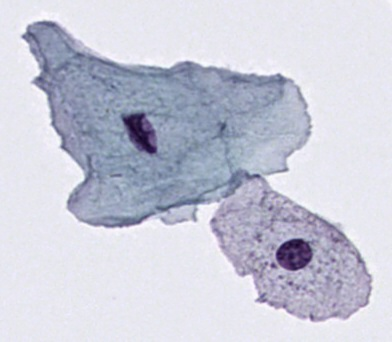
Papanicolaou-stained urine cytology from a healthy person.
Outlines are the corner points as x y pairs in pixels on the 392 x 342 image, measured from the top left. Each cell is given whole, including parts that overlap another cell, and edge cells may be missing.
1. Superficial squamous cell: [24 33 25 41 40 67 34 77 34 85 47 95 51 123 62 140 64 153 83 168 86 175 73 190 66 205 73 216 84 223 97 227 133 227 146 221 148 217 181 205 215 203 229 196 251 175 261 177 282 173 288 166 292 153 304 145 311 135 312 119 306 99 294 81 284 75 236 73 224 67 203 67 193 61 180 61 168 69 152 65 121 65 84 47 56 21 34 22]
2. Superficial squamous cell: [239 174 233 190 220 203 210 218 208 227 222 253 230 259 238 273 254 280 259 301 309 321 346 319 366 306 372 296 372 276 362 255 340 227 272 191 264 178 249 173]
2 superficial squamous cells.